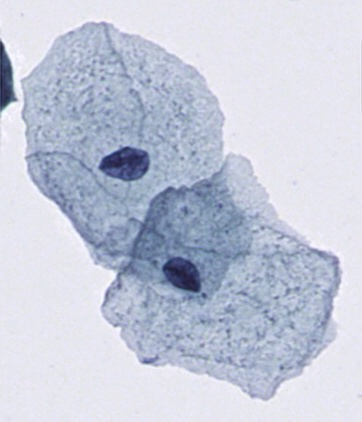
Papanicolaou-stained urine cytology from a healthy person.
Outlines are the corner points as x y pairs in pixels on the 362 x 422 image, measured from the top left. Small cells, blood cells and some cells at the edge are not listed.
Superficial squamous epithelial cell at [57 37 47 57 23 83 23 120 27 129 27 171 41 193 66 214 79 235 85 239 95 263 109 269 129 269 150 281 168 278 185 289 212 289 229 265 243 255 249 241 249 229 235 208 225 175 223 114 217 99 200 73 192 66 153 42 137 35 123 33 109 23 87 23]
Superficial squamous epithelial cell at [229 155 225 159 223 169 214 176 187 187 168 189 153 199 146 219 133 239 129 256 103 298 101 313 119 329 123 341 132 348 143 365 175 365 199 375 210 375 234 384 255 399 266 401 275 395 280 384 302 374 304 368 337 337 337 326 333 322 333 300 341 285 341 263 333 253 313 248 277 217 265 189 255 178 251 163 241 155]
In this view: 2 superficial squamous cells.